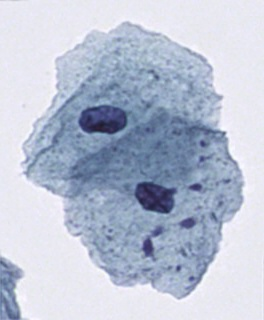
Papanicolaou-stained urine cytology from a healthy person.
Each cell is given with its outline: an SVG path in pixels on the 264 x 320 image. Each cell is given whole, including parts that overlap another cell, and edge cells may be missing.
Superficial squamous cell at d="M208 60L184 46L174 44L165 35L142 29L132 22H125L112 32H90L81 45L56 58L55 100L39 118L30 138L23 144L22 168L26 178L65 198L108 190L130 194L145 204L153 203L162 194L182 188L195 176L200 146L210 132L218 130L222 98L216 94L212 84L214 74Z"
Superficial squamous cell at d="M155 116L134 123L113 137L106 146L88 154L77 165L64 200V227L81 240L93 262L106 270L116 285L149 284L174 298H186L194 291L216 258L222 244L223 224L244 204V178L242 170L230 154L228 139L220 128L200 125L177 116Z"
In this view: 2 superficial squamous cells.